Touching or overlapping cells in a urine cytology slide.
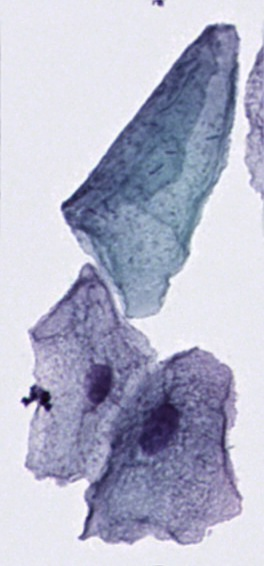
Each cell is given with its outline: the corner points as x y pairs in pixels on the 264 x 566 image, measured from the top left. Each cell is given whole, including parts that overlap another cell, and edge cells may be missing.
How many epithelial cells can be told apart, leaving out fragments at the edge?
Cells identified: 3 superficial squamous cells.
Superficial squamous cell at [230 23 208 26 184 51 150 99 117 137 98 167 62 205 62 217 84 251 95 259 118 295 124 315 128 317 149 317 162 309 170 280 188 260 192 233 201 219 204 205 217 179 226 167 230 151 230 134 236 117 240 76 240 37 236 27]
Superficial squamous cell at [89 263 82 267 74 285 47 314 35 322 29 333 36 359 35 382 28 393 28 399 38 409 30 425 28 455 25 462 34 477 52 479 60 485 69 485 78 479 88 479 94 483 108 481 127 468 140 448 146 419 160 395 158 355 136 327 124 319 103 275]
Superficial squamous cell at [228 366 203 349 193 347 156 364 140 380 115 417 108 463 86 490 88 515 82 530 83 539 100 537 108 543 135 543 152 535 160 541 194 545 203 539 210 527 234 519 242 513 244 504 227 444 228 433 238 415 234 374]